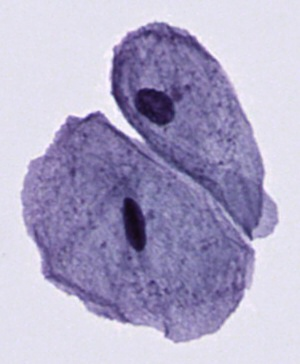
Papanicolaou-stained urine cytology from a healthy person.
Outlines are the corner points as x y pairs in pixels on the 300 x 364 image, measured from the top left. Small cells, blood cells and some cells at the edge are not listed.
- [128 33 112 52 110 70 112 94 125 119 135 127 154 156 200 182 226 210 243 235 251 240 259 240 273 233 280 216 275 202 264 192 262 186 262 158 258 153 252 128 237 100 234 86 217 59 193 35 182 28 168 26 163 22 152 22]: superficial squamous epithelial cell
- [66 119 54 136 50 148 29 164 21 192 24 225 40 249 44 276 62 292 80 299 97 316 124 324 156 328 172 342 183 344 216 332 237 308 252 284 256 256 246 232 231 216 217 187 208 180 174 168 151 153 146 146 114 128 100 112 82 118 72 116]: superficial squamous epithelial cell
Cells identified: 2 superficial squamous cells.